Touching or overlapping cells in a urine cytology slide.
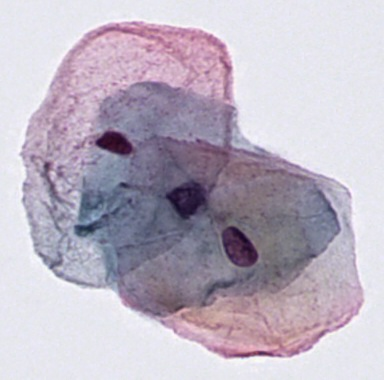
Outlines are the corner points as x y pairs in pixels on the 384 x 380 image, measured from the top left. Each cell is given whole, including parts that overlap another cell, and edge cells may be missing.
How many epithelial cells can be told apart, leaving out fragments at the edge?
Cells identified: 3 superficial squamous cells.
- [214 35 197 28 174 28 146 22 114 22 95 28 82 36 63 58 44 102 29 120 26 140 22 146 22 159 28 169 22 187 22 200 30 226 32 245 36 256 58 278 91 290 115 286 124 275 154 256 166 252 183 235 207 225 212 219 212 192 226 166 231 148 241 137 238 130 238 112 234 104 232 59 224 42]: superficial squamous epithelial cell
- [99 106 83 150 82 191 75 236 103 256 107 265 108 285 129 311 160 319 182 308 208 309 219 297 241 299 274 295 287 286 337 235 337 217 313 178 285 159 245 138 234 113 236 110 231 105 182 87 143 81 120 91]: superficial squamous epithelial cell
- [133 152 129 175 110 196 105 211 106 229 119 254 118 290 120 301 125 307 173 329 189 342 223 360 265 355 294 357 306 353 329 333 346 325 364 301 364 287 358 273 350 188 327 176 303 170 290 163 230 147 214 146 207 141 151 137]: superficial squamous epithelial cell